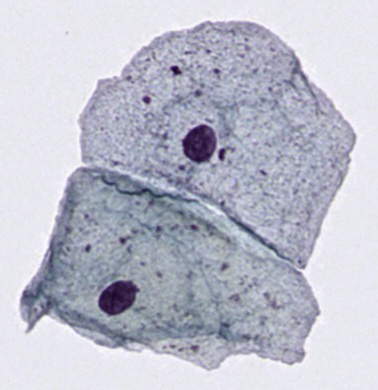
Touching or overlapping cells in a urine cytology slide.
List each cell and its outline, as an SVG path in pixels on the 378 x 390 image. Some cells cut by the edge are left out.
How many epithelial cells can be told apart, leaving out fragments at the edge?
2 superficial squamous cells.
Superficial squamous cell at d="M97 83L95 92L79 119L81 159L89 171L109 187L128 197L148 195L210 203L291 267L306 268L324 215L348 173L355 133L327 95L308 79L297 55L277 35L265 27L247 21H206L184 31H171L159 35L149 45L138 50L119 76L102 79Z"
Superficial squamous cell at d="M72 172L57 209L46 257L21 299V311L34 316L30 326L48 315L99 346L124 349L133 353L147 349L178 357L205 369H217L233 355H259L287 365L302 362L305 357V340L320 310L318 301L301 271L280 258L247 228L213 213L203 203L154 191L135 178L106 169L80 167Z"